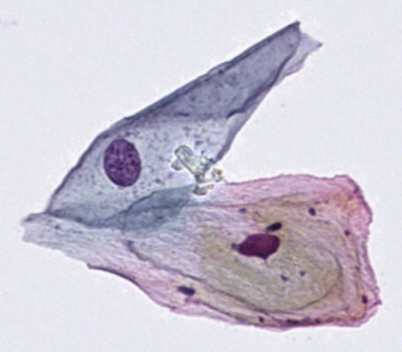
ThinPrep urine specimen, Pap stain; focal planes merged into one sharp picture.
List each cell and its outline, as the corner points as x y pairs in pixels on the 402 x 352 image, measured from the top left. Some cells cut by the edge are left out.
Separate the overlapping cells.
Cells identified: 2 superficial squamous cells.
1. Superficial squamous cell: [320 42 303 34 298 24 285 26 283 30 247 48 230 62 214 67 205 76 191 81 141 112 115 122 91 142 79 162 70 169 52 193 44 214 93 230 119 230 137 236 161 228 180 213 191 198 187 188 186 172 192 171 196 179 205 184 223 182 223 176 215 164 225 156 245 120 269 90 288 74 298 71 307 56 321 46]
2. Superficial squamous cell: [381 307 380 290 367 252 373 210 359 184 348 176 321 178 308 174 283 174 271 178 219 184 212 190 198 188 194 194 187 186 176 186 151 193 109 214 60 216 43 212 31 214 21 223 21 234 27 242 60 250 79 259 87 268 109 272 128 280 153 302 181 316 195 316 233 326 286 332 296 328 329 326 356 328 371 320]